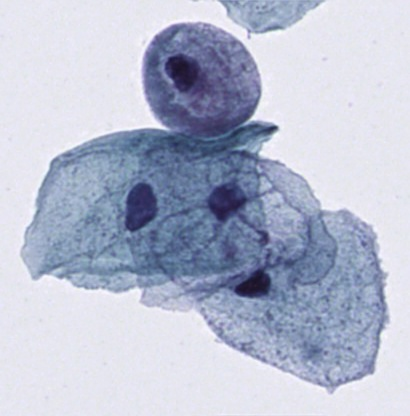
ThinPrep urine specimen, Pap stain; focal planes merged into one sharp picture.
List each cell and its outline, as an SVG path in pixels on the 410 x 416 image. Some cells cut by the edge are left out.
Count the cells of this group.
In this view: 4 superficial squamous cells.
1. Superficial squamous epithelial cell: d="M167 26L152 39L143 56V92L152 112L163 126L189 139L219 142L225 146H241V130L257 108L261 97V76L255 61L242 43L215 26L205 22H181Z"
2. Superficial squamous epithelial cell: d="M274 125L267 122H252L217 137L165 132L159 128H139L101 136L59 154L39 188L35 216L29 224L21 250V257L31 276L40 278L51 274L69 280L78 288L128 292L137 286L151 287L171 280H203L242 274L262 266L267 256L269 236L258 200L261 181L257 170V154L264 142L274 135Z"
3. Superficial squamous epithelial cell: d="M143 157L129 193L126 234L144 305H154L184 314L199 300L220 290H232L252 297L293 287L297 281L317 282L329 270L336 245L331 234L323 227L320 204L307 182L289 172L276 159L279 157L237 155L224 147L206 144L181 134L164 137Z"
4. Superficial squamous epithelial cell: d="M159 227L151 245L152 253L164 272L180 283L198 303L216 335L231 348L295 373L320 386L328 395L376 368L388 306L384 283L385 270L376 248V236L357 210H319L316 214L305 215L297 211L286 198L277 194H267L250 203L182 214Z"